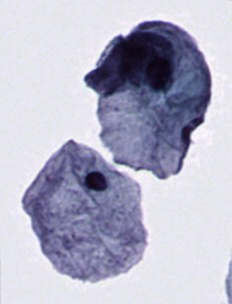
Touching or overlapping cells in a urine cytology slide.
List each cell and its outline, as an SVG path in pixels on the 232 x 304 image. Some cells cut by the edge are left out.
- d="M152 20L138 25L122 39L118 52L104 71L106 83L98 92V119L102 124L100 138L118 164L132 170H148L160 178H172L179 173L190 150L192 132L204 120L210 103L212 76L198 44L190 34L175 24Z": superficial squamous cell
- d="M70 140L44 164L23 195L22 208L32 219V228L40 240L43 252L59 273L83 282H101L127 272L144 256L148 233L142 220V191L137 183L112 168L96 150L76 140Z": superficial squamous cell
2 superficial squamous cells.